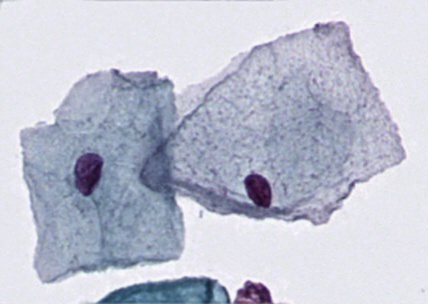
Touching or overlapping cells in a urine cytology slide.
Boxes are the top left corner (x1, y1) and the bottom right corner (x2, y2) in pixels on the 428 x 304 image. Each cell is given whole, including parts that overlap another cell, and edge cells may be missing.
1. Superficial squamous cell: x1=140, y1=22, x2=406, y2=226
2. Superficial squamous cell: x1=20, y1=70, x2=184, y2=284
2 superficial squamous cells.